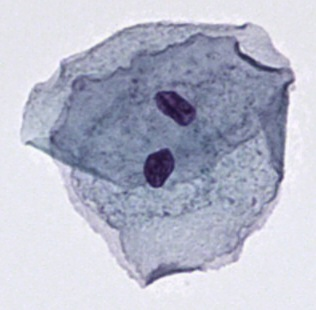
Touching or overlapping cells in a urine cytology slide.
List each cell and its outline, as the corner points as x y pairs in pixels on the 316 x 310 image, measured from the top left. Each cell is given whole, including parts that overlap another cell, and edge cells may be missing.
1. Superficial squamous cell: [295 77 288 55 260 27 249 24 225 27 211 23 163 22 135 25 100 43 81 58 60 66 33 91 27 100 19 127 20 142 27 150 45 159 128 191 193 183 203 179 238 143 254 139 292 91]
2. Superficial squamous cell: [246 25 233 37 200 29 177 45 160 53 146 55 122 71 79 80 72 87 58 123 50 135 48 153 62 164 62 180 71 204 103 239 119 266 144 287 168 275 212 271 236 262 246 238 264 225 278 203 284 175 288 92 294 82 294 73 290 67 270 67 250 54 244 44 248 33]
2 superficial squamous cells.